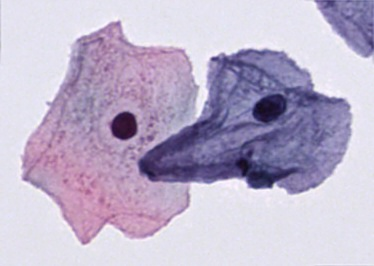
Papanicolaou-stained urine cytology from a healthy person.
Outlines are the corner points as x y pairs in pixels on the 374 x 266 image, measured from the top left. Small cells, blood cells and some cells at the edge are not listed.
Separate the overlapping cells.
2 superficial squamous cells.
- [351 107 345 99 326 97 314 89 308 72 285 53 270 49 243 49 231 55 213 55 207 67 207 99 199 121 152 148 141 159 141 171 156 183 189 185 225 179 244 179 257 189 279 185 290 193 303 193 324 182 345 155 353 123]: superficial squamous epithelial cell
- [119 21 113 21 95 33 79 37 72 45 62 87 47 109 43 121 27 139 21 159 23 180 41 189 57 203 62 217 78 241 85 245 91 243 107 225 113 225 129 239 144 239 164 228 175 215 184 211 191 202 191 169 185 155 213 129 212 123 197 120 199 87 194 79 188 54 181 48 171 45 134 45 125 39 123 26]: superficial squamous epithelial cell